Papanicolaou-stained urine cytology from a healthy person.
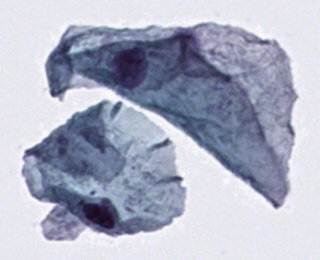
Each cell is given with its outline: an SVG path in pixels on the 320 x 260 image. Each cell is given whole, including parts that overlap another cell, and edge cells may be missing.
- d="M66 29L46 61V78L53 97L60 98L70 88H107L122 99L165 118L212 154L231 173L261 193L269 203L277 208L283 205L290 194L288 165L294 146L292 108L298 94L292 81L288 54L277 41L259 38L236 26L211 22L192 28H103L77 24Z": superficial squamous cell
- d="M24 152L22 172L31 194L38 199L56 202L71 210L84 225L96 232L111 236L154 232L168 226L184 212L186 188L176 168V147L164 130L148 116L128 106L102 100L86 112L76 114L64 126L56 128L51 135Z": superficial squamous cell
In this view: 2 superficial squamous cells.